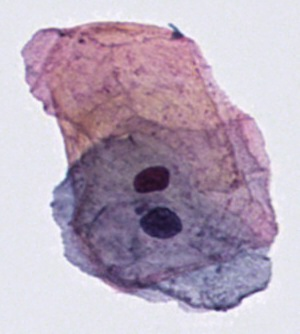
Papanicolaou-stained urine cytology from a healthy person.
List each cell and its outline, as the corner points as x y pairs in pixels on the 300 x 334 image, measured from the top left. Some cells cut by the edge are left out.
- [25 42 22 49 23 64 26 68 25 84 31 88 33 97 45 107 48 115 57 119 66 149 68 170 73 184 71 241 75 251 88 263 94 277 102 286 116 293 132 294 149 283 187 275 199 268 228 261 244 248 266 249 273 245 280 226 269 191 270 158 265 150 261 127 231 102 217 82 206 55 190 37 168 25 115 22 65 30 44 30]: superficial squamous cell
- [52 190 52 205 63 241 65 259 85 269 108 287 133 295 148 304 158 305 174 300 182 313 201 317 222 314 237 308 244 298 262 294 272 281 268 254 277 218 265 168 248 147 244 127 238 124 221 122 196 130 167 124 149 116 130 118 87 153]: superficial squamous cell
In this view: 2 superficial squamous cells.